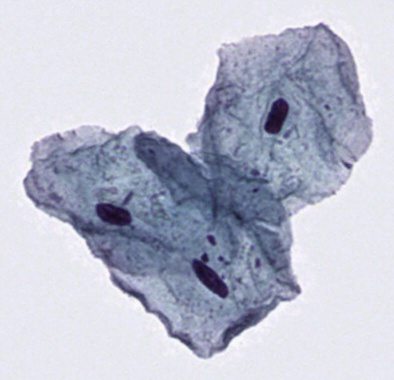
ThinPrep urine specimen, Pap stain; focal planes merged into one sharp picture.
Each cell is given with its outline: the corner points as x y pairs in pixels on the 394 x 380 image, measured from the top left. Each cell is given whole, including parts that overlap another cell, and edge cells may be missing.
Superficial squamous cell at [324 24 287 28 279 34 249 37 241 42 223 44 217 52 219 68 216 80 206 96 205 112 197 133 189 142 203 167 216 204 245 226 278 226 287 221 291 214 334 194 348 180 353 165 372 142 373 124 359 90 359 74 351 51 345 42]
Superficial squamous cell at [32 143 28 149 22 188 37 210 54 225 92 246 121 270 150 278 160 277 182 266 193 266 200 261 203 265 217 238 216 193 206 170 188 148 173 139 142 128 115 129 93 123 53 130]
Superficial squamous cell at [133 127 129 132 132 164 123 178 101 187 98 200 103 218 84 236 92 253 107 264 111 281 116 287 138 300 150 314 157 316 170 336 186 345 199 358 211 358 226 349 235 336 261 322 281 302 295 300 301 293 301 286 291 265 293 233 289 216 268 185 248 174 235 162 225 158 199 160 189 156 163 136]
In this view: 3 superficial squamous cells.